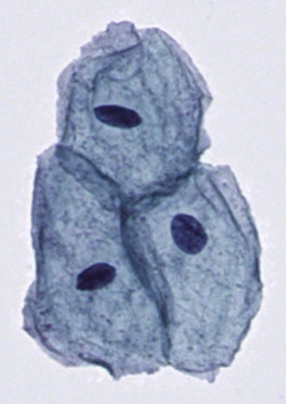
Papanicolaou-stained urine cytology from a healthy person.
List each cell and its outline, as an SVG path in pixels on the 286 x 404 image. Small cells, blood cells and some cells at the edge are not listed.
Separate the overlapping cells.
Cells identified: 3 superficial squamous cells.
Superficial squamous epithelial cell at d="M117 22L107 26L93 42L88 43L80 57L65 68L57 80V148L67 172L99 201L111 208H117L126 216L171 191L192 172L211 142L203 129V118L213 99L206 82L188 54L170 35L159 28L139 30L129 22Z"
Superficial squamous epithelial cell at d="M53 145L39 154L35 169L31 242L35 251L37 276L25 297L23 328L46 355L63 366H99L115 378H124L130 374H155L169 359V321L173 296L169 284L155 264L151 254V242L137 218L135 203L124 197L114 181L81 152L66 145Z"
Superficial squamous epithelial cell at d="M178 160L165 168L155 182L143 190L120 197L117 210L121 224V242L132 270L157 306L166 362L184 374L213 382L218 372L230 365L237 356L241 343L249 332V326L260 310L263 299L259 270L261 244L251 210L232 170L223 165Z"